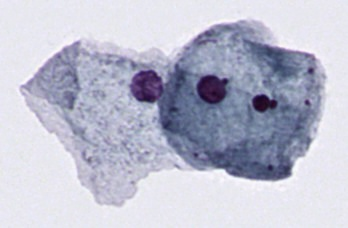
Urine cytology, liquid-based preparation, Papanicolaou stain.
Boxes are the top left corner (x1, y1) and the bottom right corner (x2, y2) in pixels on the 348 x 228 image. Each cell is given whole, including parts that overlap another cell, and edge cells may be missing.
Superficial squamous cells: x1=158, y1=20, x2=326, y2=182; x1=20, y1=40, x2=206, y2=206
Cells identified: 2 superficial squamous cells.